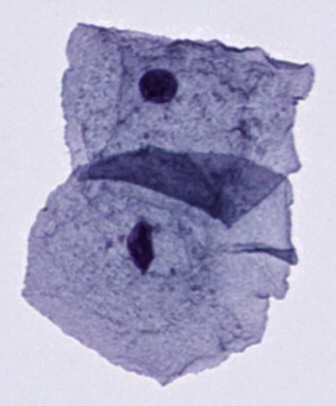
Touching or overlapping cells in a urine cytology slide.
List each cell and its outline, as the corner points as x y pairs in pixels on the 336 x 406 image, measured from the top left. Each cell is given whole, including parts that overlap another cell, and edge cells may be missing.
1. Superficial squamous epithelial cell: [70 33 66 47 68 68 62 79 62 112 66 121 64 136 70 149 73 175 87 181 108 181 152 188 190 203 218 221 232 223 263 202 283 179 299 169 300 159 294 147 292 128 298 103 307 97 314 85 315 73 312 65 272 59 260 47 235 49 214 40 173 41 159 35 109 29 86 23 78 24]
2. Superficial squamous epithelial cell: [147 145 130 151 104 153 80 167 74 167 72 175 49 194 28 235 28 259 22 297 28 305 55 322 63 332 95 350 110 363 130 373 152 377 166 385 182 375 212 369 223 363 229 355 261 342 268 321 270 302 272 299 282 299 288 295 289 273 298 261 298 253 292 245 290 211 294 193 290 183 279 173 253 161 222 153 174 153]
Cells identified: 2 superficial squamous cells.